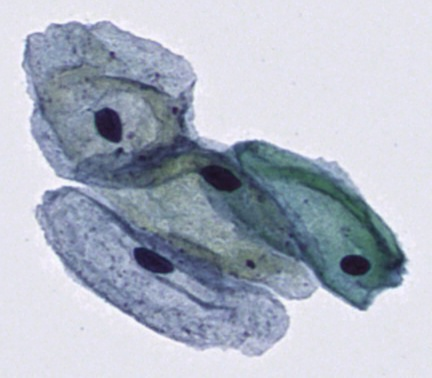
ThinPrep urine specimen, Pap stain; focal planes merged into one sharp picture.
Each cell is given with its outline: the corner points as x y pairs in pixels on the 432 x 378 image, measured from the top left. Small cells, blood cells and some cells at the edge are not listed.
1. Superficial squamous cell: [27 39 22 65 26 72 28 95 35 102 30 118 31 133 46 161 62 179 90 187 146 189 166 182 182 171 198 144 193 106 196 73 187 60 153 41 125 33 108 21 92 25 75 21 55 23]
2. Superficial squamous cell: [78 166 77 182 82 187 111 199 120 211 130 234 175 261 216 276 246 278 264 283 286 299 311 299 318 296 328 270 318 239 303 225 270 180 248 166 242 156 228 145 204 139 179 138 168 144 150 145 133 156 95 155]
3. Superficial squamous cell: [202 171 202 191 218 215 234 224 249 239 296 258 308 268 320 286 357 310 366 311 382 291 396 289 406 276 408 261 398 239 382 217 364 201 349 175 337 163 303 157 278 148 268 141 241 141 227 149 218 163]
4. Superficial squamous cell: [40 192 33 216 44 240 60 259 66 274 103 304 161 339 182 348 232 349 249 359 256 359 267 355 287 335 291 327 287 308 267 287 229 274 208 259 189 255 174 248 159 235 136 227 117 207 95 191 59 186]
In this view: 4 superficial squamous cells.